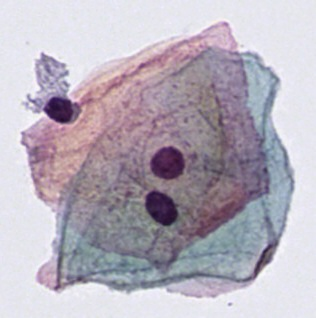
Touching or overlapping cells in a urine cytology slide.
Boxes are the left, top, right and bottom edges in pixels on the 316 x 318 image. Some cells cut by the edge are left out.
Superficial squamous cells: left=20, top=19, right=270, bottom=269; left=52, top=43, right=294, bottom=299
In this view: 2 superficial squamous cells.